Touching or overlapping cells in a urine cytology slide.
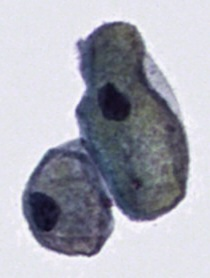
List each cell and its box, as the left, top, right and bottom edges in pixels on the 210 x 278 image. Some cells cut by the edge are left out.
1. Superficial squamous epithelial cell: left=75, top=21, right=189, bottom=221
2. Superficial squamous epithelial cell: left=21, top=139, right=115, bottom=257
Cells identified: 2 superficial squamous cells.